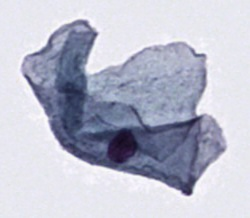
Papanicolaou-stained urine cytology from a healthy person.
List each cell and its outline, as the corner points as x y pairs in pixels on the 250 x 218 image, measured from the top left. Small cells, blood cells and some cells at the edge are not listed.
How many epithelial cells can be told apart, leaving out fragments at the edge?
2 superficial squamous cells.
- [84 18 78 18 54 32 43 49 23 58 20 66 22 78 38 97 48 121 64 132 84 125 90 108 91 50 98 31]: superficial squamous epithelial cell
- [206 57 186 43 176 41 147 47 123 64 90 76 84 92 52 117 51 127 55 137 69 153 91 165 159 179 187 195 191 194 206 168 219 159 227 148 223 131 217 121 207 113 198 115 197 105 207 82]: superficial squamous epithelial cell